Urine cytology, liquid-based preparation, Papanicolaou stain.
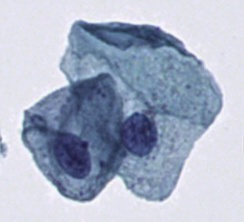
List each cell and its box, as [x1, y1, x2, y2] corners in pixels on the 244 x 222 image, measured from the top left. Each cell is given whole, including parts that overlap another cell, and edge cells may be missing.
Superficial squamous cells: [60, 21, 222, 201]; [22, 75, 126, 203]
Cells identified: 2 superficial squamous cells.